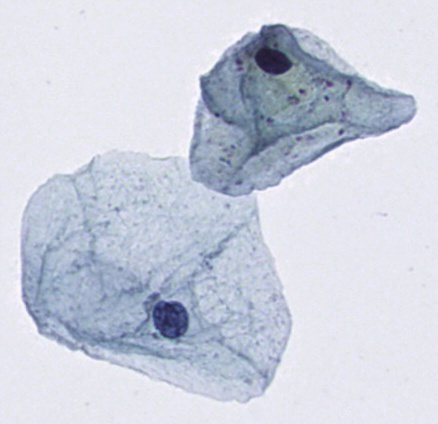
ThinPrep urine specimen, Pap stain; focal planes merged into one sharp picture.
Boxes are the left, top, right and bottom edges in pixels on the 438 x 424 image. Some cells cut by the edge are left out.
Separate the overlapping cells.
In this view: 2 superficial squamous cells.
- left=189, top=24, right=417, bottom=196: superficial squamous cell
- left=21, top=150, right=293, bottom=402: superficial squamous cell